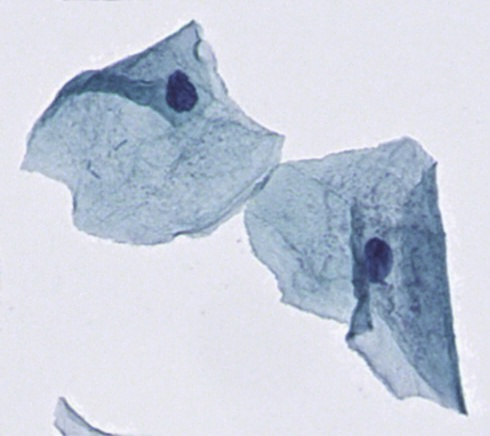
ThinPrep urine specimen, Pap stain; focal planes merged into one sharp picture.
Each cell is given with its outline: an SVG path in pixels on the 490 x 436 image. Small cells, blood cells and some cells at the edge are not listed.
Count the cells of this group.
2 superficial squamous cells.
Superficial squamous epithelial cell at d="M197 22H190L155 46L119 60L104 70L81 72L59 90L31 128L21 168L26 172L45 174L71 188L73 222L79 230L98 238L137 246L165 244L179 236L205 237L239 212L280 162L285 145L283 136L249 120L238 109L225 89L217 72L213 49L206 42L203 29Z"
Superficial squamous epithelial cell at d="M272 169L245 204L243 222L252 252L277 278L281 300L289 306L315 316L347 324L349 326L348 344L365 359L393 395L398 398H427L456 412H463L465 402L455 350L453 309L447 281V240L439 210L437 166L432 157L415 140L399 138L371 148L346 150L312 160L282 162Z"